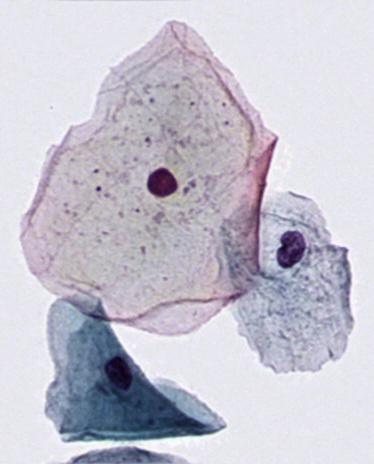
Urine cytology, liquid-based preparation, Papanicolaou stain.
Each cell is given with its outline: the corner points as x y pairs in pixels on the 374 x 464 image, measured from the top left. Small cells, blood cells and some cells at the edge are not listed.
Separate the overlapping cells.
3 superficial squamous cells.
Superficial squamous cell at [178 20 164 25 153 40 126 57 107 74 97 94 92 118 73 126 64 140 53 146 47 154 35 199 21 218 21 245 26 262 48 291 69 301 92 318 111 320 163 336 182 336 195 331 218 311 250 291 257 282 259 217 267 174 277 136 263 126 261 116 245 98 233 74 215 58 192 27]
Superficial squamous cell at [245 200 230 211 223 222 219 237 221 254 233 293 233 316 238 328 257 352 263 366 280 374 317 372 327 363 341 358 355 325 349 306 353 281 349 252 345 247 333 244 323 214 310 198 295 192 279 192 267 198 261 196]
Superficial squamous cell at [52 305 47 314 47 345 55 364 55 377 47 388 45 412 65 442 131 444 183 436 209 436 225 428 225 422 219 414 175 382 163 378 153 384 148 380 140 365 118 340 97 296 77 294 61 298]